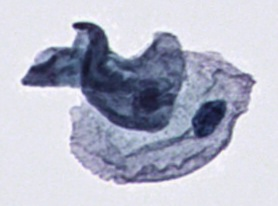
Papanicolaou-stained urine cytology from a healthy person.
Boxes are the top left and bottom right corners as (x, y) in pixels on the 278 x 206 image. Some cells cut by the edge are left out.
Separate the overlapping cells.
Cells identified: 3 superficial squamous cells.
1. Superficial squamous cell: (73, 23), (187, 133)
2. Superficial squamous cell: (23, 45), (125, 93)
3. Superficial squamous cell: (69, 51), (255, 185)